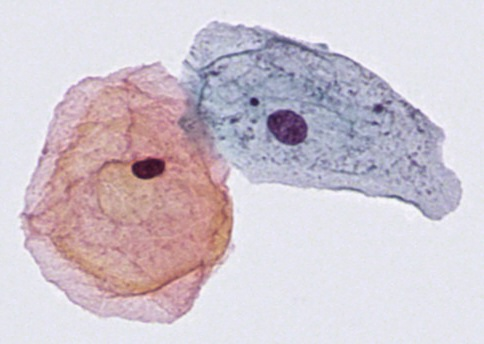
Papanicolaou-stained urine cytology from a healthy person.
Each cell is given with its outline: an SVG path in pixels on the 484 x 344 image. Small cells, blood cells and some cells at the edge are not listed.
- d="M194 38L180 74V87L184 96L180 124L195 152L213 161L214 174L218 180L225 179L232 167L240 170L255 184H287L300 188L342 190L408 202L430 220H442L458 206L462 196V184L442 160L443 132L420 110L397 95L381 77L366 67L332 52L326 44L294 40L259 26L212 22L202 28Z": superficial squamous cell
- d="M152 62L122 68L101 78H86L65 93L52 114L40 158L26 188L20 224L24 232V248L40 266L42 276L53 286L60 288L68 300L101 318L171 324L192 310L207 279L230 254L234 202L226 186V180L230 176V164L216 149L214 130L206 108L198 96L172 76L164 65Z": superficial squamous cell
Cells identified: 2 superficial squamous cells.